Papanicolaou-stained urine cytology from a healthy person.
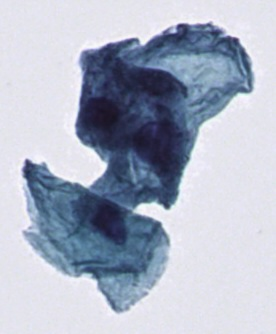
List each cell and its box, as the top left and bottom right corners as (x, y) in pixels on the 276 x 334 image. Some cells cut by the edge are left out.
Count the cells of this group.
Cells identified: 2 superficial squamous cells.
1. Superficial squamous cell: (75, 23), (254, 237)
2. Superficial squamous cell: (22, 162), (171, 312)